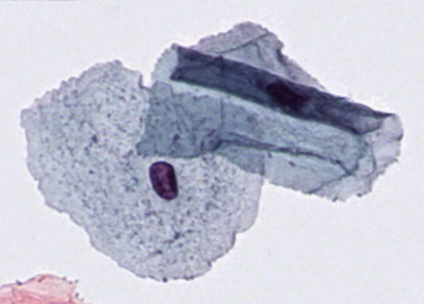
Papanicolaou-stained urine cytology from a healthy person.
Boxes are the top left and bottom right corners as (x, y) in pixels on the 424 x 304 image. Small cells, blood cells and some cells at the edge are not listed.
Superficial squamous epithelial cell at (142, 22), (402, 202)
Superficial squamous epithelial cell at (22, 62), (266, 282)
2 superficial squamous cells.